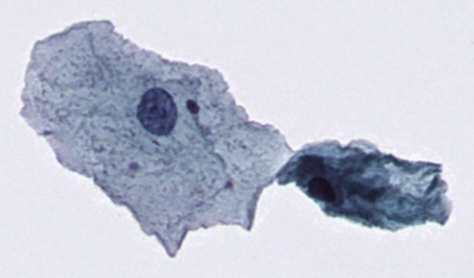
Papanicolaou-stained urine cytology from a healthy person.
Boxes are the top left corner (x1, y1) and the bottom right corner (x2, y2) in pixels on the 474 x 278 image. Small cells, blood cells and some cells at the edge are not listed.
Superficial squamous cells: x1=21, y1=19, x2=291, y2=257; x1=277, y1=139, x2=453, y2=231
In this view: 2 superficial squamous cells.